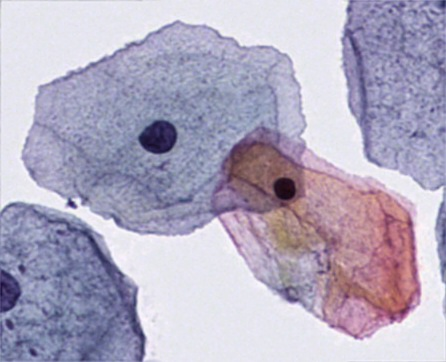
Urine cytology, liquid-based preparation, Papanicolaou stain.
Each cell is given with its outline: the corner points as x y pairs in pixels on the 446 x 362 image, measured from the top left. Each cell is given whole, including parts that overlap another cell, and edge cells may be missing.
Superficial squamous epithelial cell at [287 55 267 45 243 47 235 39 205 25 188 25 179 21 166 25 91 65 75 69 41 85 35 97 35 119 25 139 21 160 32 179 43 189 67 199 79 199 93 213 106 217 122 229 133 233 189 235 223 213 270 209 287 198 299 175 299 158 305 150 301 137 307 123 301 107 301 89 295 77 293 63]
Superficial squamous epithelial cell at [231 149 218 183 211 193 211 205 219 216 220 224 260 282 284 301 299 303 333 330 353 339 369 339 380 328 399 323 413 313 423 297 423 287 419 277 415 237 415 206 410 200 387 189 374 177 358 177 342 171 309 151 302 140 264 129 252 133]
In this view: 2 superficial squamous cells.